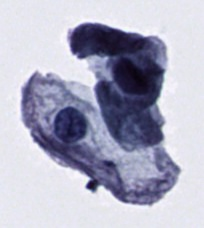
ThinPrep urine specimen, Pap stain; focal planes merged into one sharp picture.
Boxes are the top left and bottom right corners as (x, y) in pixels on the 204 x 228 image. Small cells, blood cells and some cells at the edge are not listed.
- (67, 23), (168, 152): superficial squamous cell
- (22, 72), (180, 206): superficial squamous cell
2 superficial squamous cells.